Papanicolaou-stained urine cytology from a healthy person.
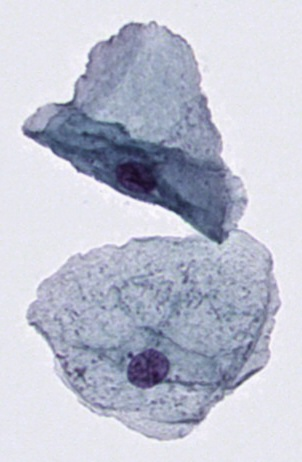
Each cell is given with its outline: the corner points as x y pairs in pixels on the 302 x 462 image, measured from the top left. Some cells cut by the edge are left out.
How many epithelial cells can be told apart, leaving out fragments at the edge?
2 superficial squamous cells.
Superficial squamous cell at [128 23 117 35 99 42 92 48 83 76 75 84 74 102 67 105 43 105 21 127 23 135 66 159 82 174 89 175 124 195 165 205 199 232 221 241 239 223 247 207 247 198 240 179 232 174 221 157 221 135 211 121 207 99 201 91 201 75 195 55 183 37 158 23]
Superficial squamous cell at [268 249 240 229 222 239 201 235 137 237 123 246 95 247 87 253 73 255 59 271 40 283 35 300 27 308 26 318 31 327 52 347 55 354 53 367 57 377 76 394 83 405 98 415 113 417 149 438 176 441 189 435 227 393 259 373 269 362 275 314 281 306 281 299 273 274 273 257]